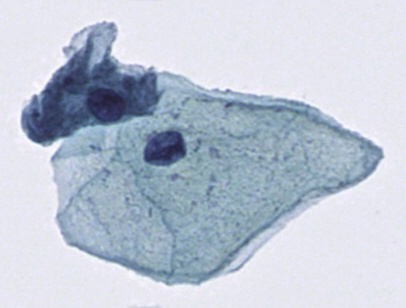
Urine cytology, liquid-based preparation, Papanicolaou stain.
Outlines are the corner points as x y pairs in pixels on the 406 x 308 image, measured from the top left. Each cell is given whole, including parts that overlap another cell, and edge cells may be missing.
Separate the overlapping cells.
In this view: 2 superficial squamous cells.
Superficial squamous epithelial cell at [115 24 93 24 69 40 65 50 66 62 55 72 39 96 33 96 21 113 21 126 28 139 38 144 53 144 89 124 113 126 152 109 157 99 153 71 142 66 126 66 111 57 111 50 119 34 119 28]
Superficial squamous epithelial cell at [57 226 69 245 91 256 120 264 164 284 200 284 239 270 295 216 319 200 365 180 381 162 383 152 377 144 343 128 329 115 303 102 271 96 204 90 173 72 157 72 150 68 128 70 123 66 115 66 97 76 91 90 90 124 69 134 51 160 51 170 59 192]